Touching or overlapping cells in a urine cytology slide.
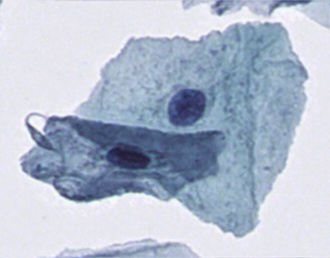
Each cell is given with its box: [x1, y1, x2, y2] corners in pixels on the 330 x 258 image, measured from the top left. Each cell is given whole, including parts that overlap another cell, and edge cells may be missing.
Superficial squamous cells: [21, 21, 307, 237]; [21, 115, 225, 203]
In this view: 2 superficial squamous cells.